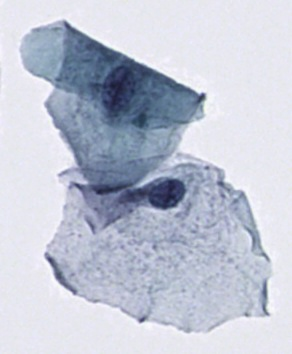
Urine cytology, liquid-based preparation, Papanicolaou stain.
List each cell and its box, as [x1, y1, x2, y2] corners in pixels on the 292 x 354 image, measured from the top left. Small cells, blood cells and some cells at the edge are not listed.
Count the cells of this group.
In this view: 2 superficial squamous cells.
Superficial squamous cells: [22, 21, 204, 191]; [44, 153, 272, 333]